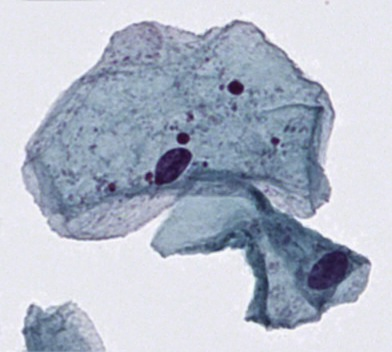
Papanicolaou-stained urine cytology from a healthy person.
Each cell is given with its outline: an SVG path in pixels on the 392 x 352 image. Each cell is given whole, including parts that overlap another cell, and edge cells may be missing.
1. Superficial squamous cell: d="M331 96L321 81L256 20L232 18L200 33L184 27L160 26L149 22L128 24L111 38L95 66L46 111L37 124L26 151L22 187L26 197L61 234L81 244H100L122 237L153 221L189 191L229 194L244 202L274 205L292 216L314 217L330 195V203L332 183L327 167L328 139L331 132Z"
2. Superficial squamous cell: d="M151 236V249L165 258L204 256L225 246L246 249L249 253L251 290L244 303L242 319L258 321L277 331L289 332L315 324L324 319L335 305L357 298L356 302L372 282L370 265L362 251L318 237L289 207L237 173L226 169L202 166L185 177L176 189L170 211L160 220Z"
2 superficial squamous cells.